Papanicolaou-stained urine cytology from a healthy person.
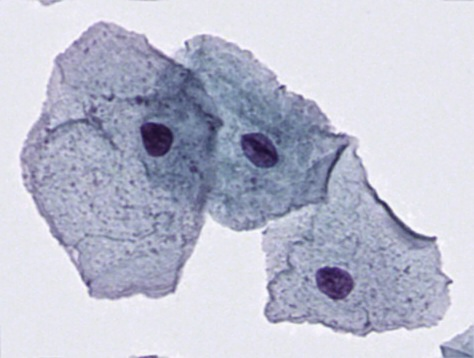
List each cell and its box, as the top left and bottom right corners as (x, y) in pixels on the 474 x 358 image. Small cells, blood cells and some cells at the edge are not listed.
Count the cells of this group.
3 superficial squamous cells.
- (143, 35), (357, 231): superficial squamous cell
- (19, 21), (219, 299): superficial squamous cell
- (261, 135), (451, 337): superficial squamous cell